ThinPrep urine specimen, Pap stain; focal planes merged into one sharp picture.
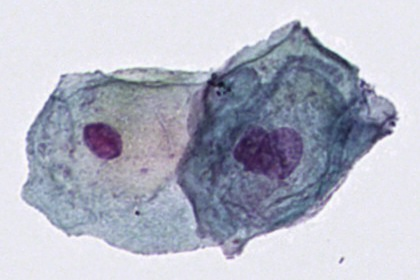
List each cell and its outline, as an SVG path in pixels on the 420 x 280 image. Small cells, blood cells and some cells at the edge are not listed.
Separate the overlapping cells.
2 superficial squamous cells.
Superficial squamous cell at d="M298 22L286 23L273 31L266 40L236 52L223 67L211 73L190 100V142L176 172V180L190 203L204 240L210 244H222L231 238L246 240L296 226L316 216L344 184L352 166L375 143L391 134L398 122V112L393 104L378 96L372 87L360 80V74L353 63L321 45L309 29Z"
Superficial squamous cell at d="M62 76L28 131L26 155L30 172L21 192L23 201L42 212L50 222L70 236H95L116 248L135 254L189 252L220 246L234 236L236 216L224 194V183L228 174V152L216 126L218 92L212 83V77L203 72L162 68H125L112 74L83 72Z"